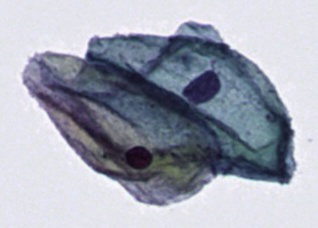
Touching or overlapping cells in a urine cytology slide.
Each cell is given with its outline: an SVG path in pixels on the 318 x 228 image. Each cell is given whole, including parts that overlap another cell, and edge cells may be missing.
Superficial squamous cell at d="M90 39L85 56L87 77L105 104L143 146L165 158L197 162L215 174H235L249 180L287 184L297 168L293 153L295 133L283 100L261 68L228 47L213 26L185 22L171 36L116 34Z"
Superficial squamous cell at d="M26 64L23 70L24 85L29 94L49 114L71 148L93 170L115 178L141 203L152 206L179 203L201 192L217 174L225 172L227 152L221 133L211 120L191 108L177 94L99 56H88L82 60L77 56L40 52Z"
Cells identified: 2 superficial squamous cells.